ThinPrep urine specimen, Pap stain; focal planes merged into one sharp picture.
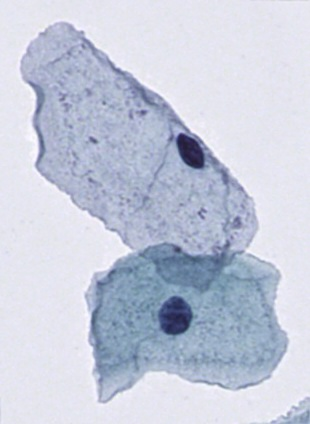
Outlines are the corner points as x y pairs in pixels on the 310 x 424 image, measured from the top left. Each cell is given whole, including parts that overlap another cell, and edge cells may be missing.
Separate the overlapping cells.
Cells identified: 2 superficial squamous cells.
1. Superficial squamous epithelial cell: [48 27 33 40 21 62 21 75 37 95 33 114 33 126 39 142 39 154 35 163 37 171 79 207 100 219 108 229 122 237 124 243 153 264 168 282 186 290 203 290 209 287 235 256 245 252 257 232 259 224 252 198 217 156 180 121 161 96 115 66 90 43 88 37 73 26 59 22]
2. Superficial squamous epithelial cell: [85 294 85 301 91 310 91 325 87 338 95 358 93 378 97 387 97 398 102 404 107 404 121 391 132 387 143 374 153 370 173 372 191 382 211 384 225 390 241 390 268 379 289 348 289 338 277 321 275 299 281 280 279 270 250 254 223 250 217 254 193 256 162 242 128 254 103 272 97 272]